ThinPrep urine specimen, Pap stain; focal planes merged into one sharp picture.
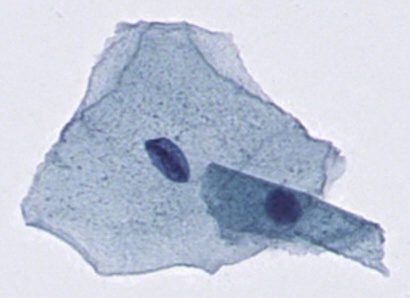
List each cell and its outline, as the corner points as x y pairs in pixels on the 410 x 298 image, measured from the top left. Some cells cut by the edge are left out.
1. Superficial squamous epithelial cell: [118 24 95 63 82 103 69 123 61 129 61 135 48 150 34 175 30 191 21 204 25 222 69 243 104 277 153 273 175 265 191 265 207 273 214 273 223 266 251 257 287 238 303 212 313 203 321 201 321 195 328 185 339 179 346 169 346 160 339 149 325 139 311 137 293 115 267 97 240 61 235 42 229 33 205 30 182 21 123 21]
2. Superficial squamous epithelial cell: [202 176 201 187 207 211 220 235 230 244 248 249 281 251 295 256 347 253 370 263 394 279 385 262 387 232 383 223 366 219 345 207 283 184 270 183 230 166 212 163]
2 superficial squamous cells.